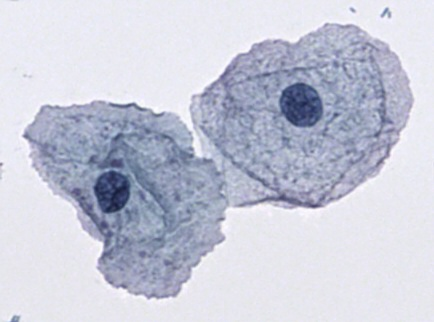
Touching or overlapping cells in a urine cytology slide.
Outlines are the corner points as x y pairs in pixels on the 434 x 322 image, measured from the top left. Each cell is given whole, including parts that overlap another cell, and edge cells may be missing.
- [386 43 373 39 355 25 336 23 319 27 295 43 283 39 268 39 256 43 247 53 235 57 219 79 192 99 193 126 199 134 205 155 215 168 220 191 229 205 249 207 269 203 284 209 316 209 343 198 379 173 398 140 413 106 409 79 399 58]: superficial squamous epithelial cell
- [41 107 33 123 23 133 31 145 32 167 53 193 77 209 81 227 105 246 97 264 101 275 114 287 151 299 170 299 179 294 196 264 223 239 221 224 227 209 227 199 215 163 196 153 191 133 177 114 155 113 134 103 117 105 107 101 66 107]: superficial squamous epithelial cell
2 superficial squamous cells.